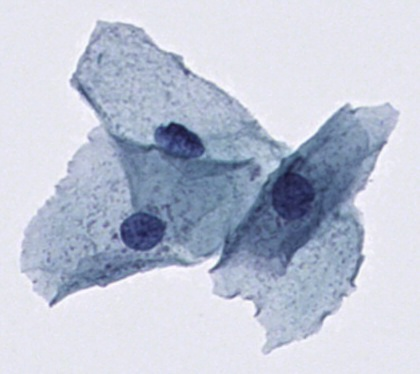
Urine cytology, liquid-based preparation, Papanicolaou stain.
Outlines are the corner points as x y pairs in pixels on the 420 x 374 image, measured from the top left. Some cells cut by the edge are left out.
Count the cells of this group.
In this view: 3 superficial squamous cells.
Superficial squamous epithelial cell at [97 24 76 65 76 71 70 78 70 85 93 108 100 119 101 127 114 141 138 208 150 215 164 217 177 235 188 239 195 228 216 217 228 203 232 193 241 187 255 185 256 187 254 199 246 215 265 202 274 178 292 159 288 147 266 133 242 103 193 73 180 55 160 49 140 28 108 21]
Superficial squamous epithelial cell at [266 177 252 167 228 165 185 145 140 143 121 137 106 126 99 125 89 132 87 142 78 149 68 164 68 175 60 181 53 195 27 226 20 253 20 269 29 276 36 293 45 302 55 305 66 295 79 289 104 287 134 273 171 265 198 265 217 255 229 238 244 225 263 197]
Superficial squamous epithelial cell at [395 104 338 105 270 170 240 221 225 240 210 272 210 289 217 297 245 295 255 300 259 326 267 340 268 352 311 336 329 318 333 308 347 296 357 280 364 246 357 201 360 189 369 177 380 150 397 125 399 109]